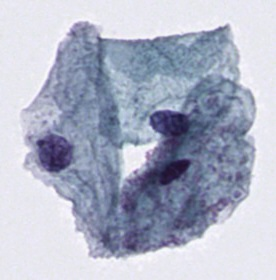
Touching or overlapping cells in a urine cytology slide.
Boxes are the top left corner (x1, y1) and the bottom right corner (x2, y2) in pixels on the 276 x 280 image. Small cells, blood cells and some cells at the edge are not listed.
Superficial squamous epithelial cell at x1=95, y1=24, x2=240, y2=148
Superficial squamous epithelial cell at x1=21, y1=20, x2=124, y2=260
Superficial squamous epithelial cell at x1=120, y1=73, x2=257, y2=254
3 superficial squamous cells.